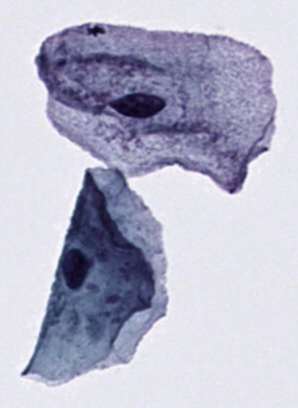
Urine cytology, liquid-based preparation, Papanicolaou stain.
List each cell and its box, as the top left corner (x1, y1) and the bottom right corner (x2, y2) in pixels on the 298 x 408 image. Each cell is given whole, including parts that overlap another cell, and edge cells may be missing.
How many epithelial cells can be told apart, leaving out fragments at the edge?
Cells identified: 2 superficial squamous cells.
1. Superficial squamous epithelial cell: x1=35, y1=22, x2=277, y2=194
2. Superficial squamous epithelial cell: x1=23, y1=168, x2=167, y2=386